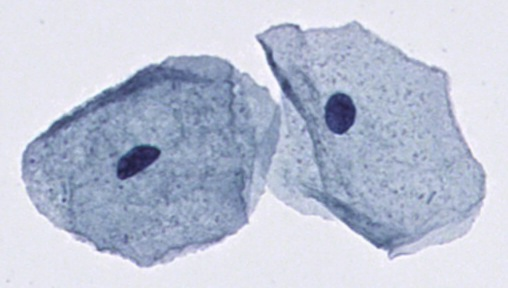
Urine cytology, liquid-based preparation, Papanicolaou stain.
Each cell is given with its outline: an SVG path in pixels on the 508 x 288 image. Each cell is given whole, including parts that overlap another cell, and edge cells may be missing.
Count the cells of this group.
Cells identified: 2 superficial squamous cells.
1. Superficial squamous epithelial cell: d="M258 33L256 38L282 91V104L278 108L276 122L264 143L262 156L264 180L272 193L300 214L338 218L356 234L391 256H402L426 246L445 244L470 230L486 196V174L460 132L450 98V76L436 66L408 58L398 48L384 42L358 22H348L336 28L303 30L294 24H277Z"
2. Superficial squamous epithelial cell: d="M216 56H170L159 64L142 68L128 81L106 88L53 123L45 133L30 142L22 154V180L34 205L52 224L66 230L76 240L92 244L99 252L121 256L143 268L167 264L178 256L207 248L236 233L246 224L266 188L267 172L280 137V111L272 100V94L253 77L240 73L230 62Z"